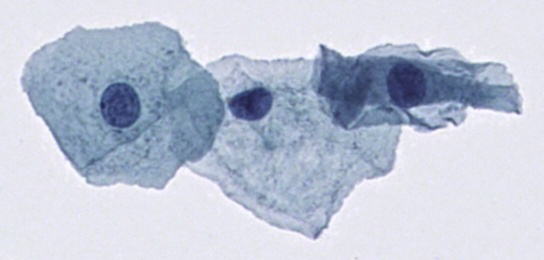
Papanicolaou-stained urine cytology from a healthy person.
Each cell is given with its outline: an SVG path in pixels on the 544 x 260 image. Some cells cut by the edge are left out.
1. Superficial squamous cell: d="M314 60V83L326 104V110L334 123L351 132L409 126L419 132H435L440 128L461 125L470 108L519 114L522 111L520 92L510 72L503 65L496 62H468L452 48H436L425 52L414 44H383L354 58L322 48Z"
2. Superficial squamous cell: d="M168 26L158 22H146L100 30L76 28L58 41L50 42L34 52L24 66L20 83L33 108L48 124L57 144L76 172L92 186H108L119 182L142 188H164L182 165L192 164L207 154L226 120V104L219 82L195 63L184 46L181 35Z"
3. Superficial squamous cell: d="M193 68L166 98L168 141L173 156L179 164H185L194 174L216 182L225 195L272 226L318 238L358 182L380 178L394 168L402 120L392 105L372 104L370 102V84L373 76L359 58L342 56L334 50L324 48L314 60H253L246 56H224L214 60L207 68Z"
3 superficial squamous cells.